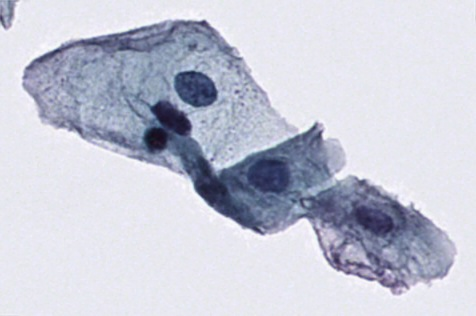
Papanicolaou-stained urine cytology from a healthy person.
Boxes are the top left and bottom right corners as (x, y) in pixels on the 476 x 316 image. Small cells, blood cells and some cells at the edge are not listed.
1. Superficial squamous epithelial cell: (22, 20), (294, 186)
2. Superficial squamous epithelial cell: (190, 125), (344, 234)
3. Superficial squamous epithelial cell: (302, 176), (456, 296)
3 superficial squamous cells.